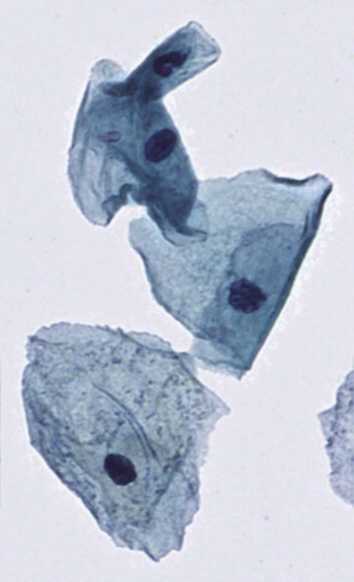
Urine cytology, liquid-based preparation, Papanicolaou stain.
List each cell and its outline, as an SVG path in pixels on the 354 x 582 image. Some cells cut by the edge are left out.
1. Superficial squamous cell: d="M200 24L193 21L180 28L156 47L132 72L127 86L136 99L159 101L163 95L200 74L219 59L220 48Z"
2. Superficial squamous cell: d="M100 61L91 72V82L77 113L73 141L69 149L67 175L75 202L85 217L95 225H107L122 207L128 203H137L146 208L149 219L167 236L177 241L199 238L203 235V226L197 216L198 179L181 143L178 129L161 103L162 91L137 71L130 78L124 79L113 61Z"
3. Superficial squamous cell: d="M325 175L297 179L279 177L265 169H252L229 179L218 177L201 183L196 197L187 206L176 209L156 202L148 206L146 217H137L130 221L129 244L145 263L151 293L172 318L194 335L191 351L204 369L241 377L253 364L286 303L303 257L319 229L325 199L333 187Z"
4. Superficial squamous cell: d="M37 330L27 341L29 361L23 373L21 387L29 440L57 477L81 497L102 530L116 544L124 549L143 551L154 561L163 559L167 553L183 545L185 531L197 513L201 499L199 469L208 455L209 433L217 421L228 413L229 408L201 383L192 357L179 353L161 337L142 331L127 333L115 327H92L74 323H54Z"
4 superficial squamous cells.